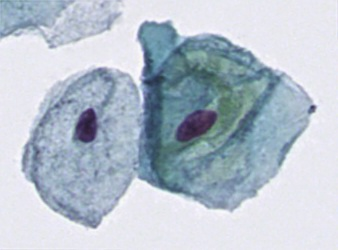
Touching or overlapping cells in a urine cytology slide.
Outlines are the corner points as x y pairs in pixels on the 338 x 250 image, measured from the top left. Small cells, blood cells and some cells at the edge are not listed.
Superficial squamous epithelial cell at [147 21 139 27 139 39 145 50 145 68 141 77 143 122 135 167 137 176 159 189 183 195 209 209 230 211 256 194 275 177 289 149 309 125 309 119 315 111 313 100 289 76 265 66 252 52 221 35 202 33 180 39 169 49 159 48 161 27]
Superficial squamous epithelial cell at [109 67 85 69 54 84 39 107 31 136 21 155 24 175 33 183 43 202 56 213 90 229 99 227 100 222 115 209 135 179 141 159 146 150 155 143 157 135 155 115 145 107 145 101 133 77 125 71]
Cells identified: 2 superficial squamous cells.